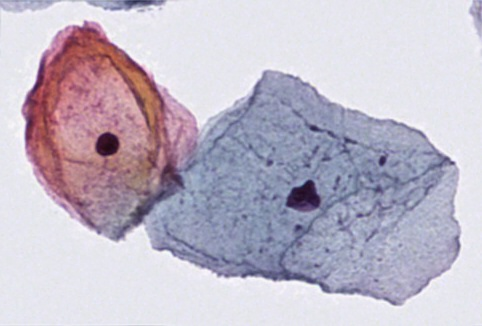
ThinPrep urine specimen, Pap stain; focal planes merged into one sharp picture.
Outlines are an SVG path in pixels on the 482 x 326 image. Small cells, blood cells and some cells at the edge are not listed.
1. Superficial squamous epithelial cell: d="M88 21L79 25H68L60 30L39 61L37 80L25 96L21 107V114L25 119V155L33 167L36 180L53 201L86 228L105 238L121 241L143 223L155 205L183 187L185 169L191 165L197 151L199 127L195 117L177 99L159 87L146 68L109 41L100 24Z"
2. Superficial squamous epithelial cell: d="M145 209L143 223L153 248L158 251H170L183 261L203 267L217 276L264 277L273 281L293 279L314 283L327 293L363 295L391 305H403L423 290L430 280L451 267L461 249V230L453 211L459 169L451 159L437 151L425 135L413 127H407L399 121L374 119L359 111L345 109L325 99L315 88L299 78L279 71L265 72L252 92L209 120L191 155L181 165L166 171L156 196Z"
Cells identified: 2 superficial squamous cells.